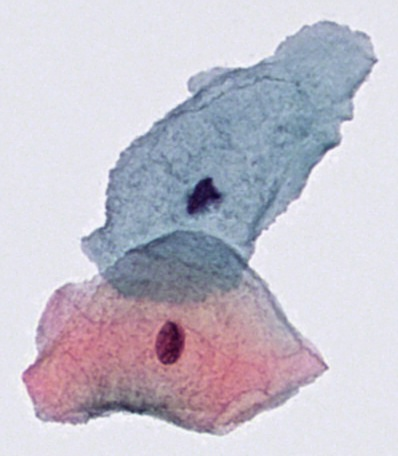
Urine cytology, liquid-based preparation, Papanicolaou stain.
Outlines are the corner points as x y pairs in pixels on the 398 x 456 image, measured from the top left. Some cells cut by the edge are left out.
Superficial squamous cell at [367 35 326 20 311 24 279 46 275 58 269 58 250 68 214 68 189 78 187 86 191 92 190 99 174 108 146 134 133 140 124 149 107 178 105 222 101 228 84 237 81 242 84 254 98 266 103 279 125 297 164 304 188 304 205 296 234 289 247 270 247 262 253 254 259 234 271 226 278 215 298 197 317 162 341 142 339 126 352 116 353 96 376 62 373 44]
Superficial squamous cell at [327 363 318 349 289 322 265 280 251 270 240 253 209 233 200 230 179 230 136 248 87 281 69 282 57 288 49 296 37 324 37 356 21 379 33 402 35 415 43 422 83 424 97 417 126 412 152 416 192 432 224 436 256 417 259 412 277 408 295 396 302 387 326 372]
In this view: 2 superficial squamous cells.